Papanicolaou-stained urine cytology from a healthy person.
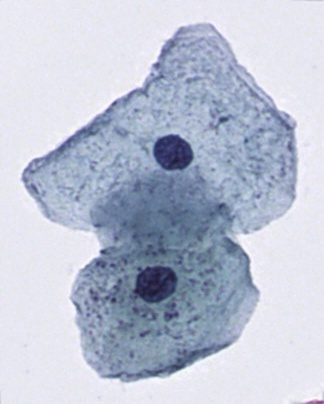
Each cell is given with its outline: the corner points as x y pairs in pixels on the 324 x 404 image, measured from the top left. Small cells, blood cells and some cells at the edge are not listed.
- [296 122 275 107 248 70 236 62 234 53 220 32 207 22 182 27 165 43 142 88 115 101 54 152 32 160 22 174 22 182 28 194 49 220 76 230 94 230 100 244 108 250 124 250 140 258 161 260 212 236 254 232 289 211 296 197 298 172]: superficial squamous cell
- [194 168 154 170 115 189 98 205 94 230 102 252 79 271 70 291 70 300 76 308 76 325 80 330 84 358 102 378 137 382 146 378 164 378 234 344 256 310 260 292 252 282 250 258 243 247 231 238 230 216 226 206 203 175]: superficial squamous cell
Cells identified: 2 superficial squamous cells.